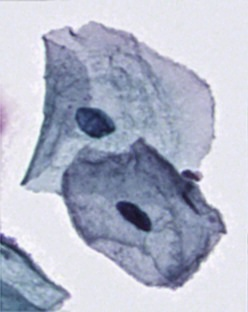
Touching or overlapping cells in a urine cytology slide.
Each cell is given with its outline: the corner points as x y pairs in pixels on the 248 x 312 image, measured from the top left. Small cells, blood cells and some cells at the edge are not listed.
- [42 36 46 52 44 118 38 146 22 180 22 186 30 192 56 192 66 202 86 198 102 198 108 202 136 202 143 198 144 191 147 189 159 192 174 191 180 183 179 170 194 170 212 148 214 98 208 84 187 67 162 57 123 30 108 28 100 22 89 22 78 30 62 26]: superficial squamous cell
- [88 150 70 166 62 188 70 222 79 236 91 249 111 259 145 286 175 290 184 285 200 270 226 232 221 212 205 200 198 188 198 178 193 174 178 173 162 154 144 142 137 142 123 152]: superficial squamous cell
2 superficial squamous cells.